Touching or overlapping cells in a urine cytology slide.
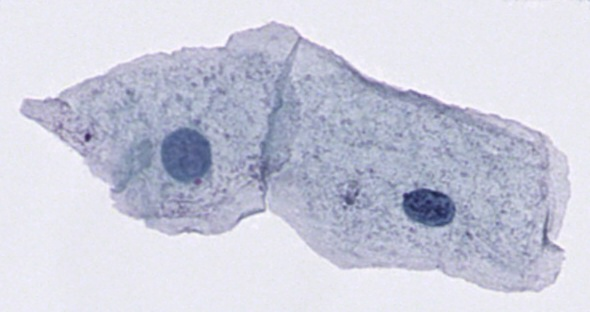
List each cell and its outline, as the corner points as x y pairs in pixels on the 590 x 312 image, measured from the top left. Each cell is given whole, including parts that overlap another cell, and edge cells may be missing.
- [301 37 294 28 271 22 259 28 236 32 226 43 216 48 189 46 173 54 158 52 123 63 103 76 76 84 59 96 43 100 26 100 21 104 21 110 27 118 41 124 45 130 83 156 95 176 105 180 111 188 111 200 118 211 138 218 149 227 166 234 222 234 246 217 267 210 269 186 287 164 301 118 301 107 291 80 293 54]: superficial squamous cell
- [297 40 291 52 289 72 277 89 275 104 267 119 267 130 261 149 261 175 269 210 289 222 318 254 345 270 441 270 453 278 467 280 499 292 541 292 554 283 565 260 557 238 569 201 569 167 566 158 545 134 495 114 445 104 425 94 377 82 363 76 359 70 325 47 306 39]: superficial squamous cell
2 superficial squamous cells.